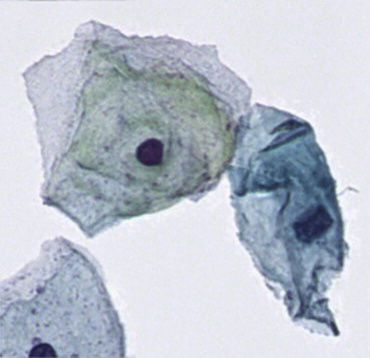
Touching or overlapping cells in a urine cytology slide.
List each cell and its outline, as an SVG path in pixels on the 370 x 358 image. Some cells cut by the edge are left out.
- d="M213 45H193L165 35L130 37L107 25L89 21L76 28L72 41L61 52L40 59L27 69L23 80L35 112V129L45 170L40 191L43 201L65 213L80 230L93 237L128 217L163 211L181 199H198L215 188L232 163L233 155L245 133L251 91L248 84L220 62Z": superficial squamous cell
- d="M253 103L246 114L229 128L227 177L231 187L237 237L249 251L267 286L283 297L289 317L312 333L335 337L338 335V329L329 307L327 291L343 273L345 259L349 255V243L345 239V222L337 200V185L325 154L317 145L315 131L307 121L275 107Z": superficial squamous cell
In this view: 2 superficial squamous cells.